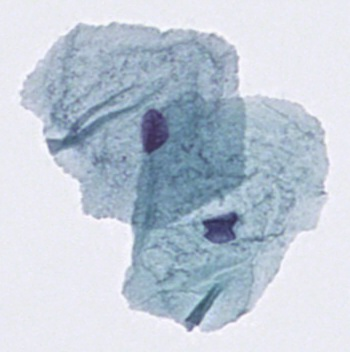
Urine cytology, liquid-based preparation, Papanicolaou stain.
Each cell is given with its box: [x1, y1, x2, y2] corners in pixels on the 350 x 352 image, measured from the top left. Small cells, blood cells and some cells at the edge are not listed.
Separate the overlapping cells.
2 superficial squamous cells.
- [21, 22, 245, 224]: superficial squamous epithelial cell
- [121, 96, 329, 332]: superficial squamous epithelial cell